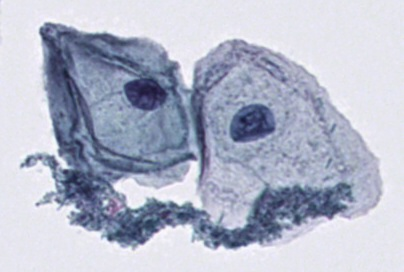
Papanicolaou-stained urine cytology from a healthy person.
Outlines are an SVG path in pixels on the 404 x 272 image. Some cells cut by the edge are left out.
1. Superficial squamous epithelial cell: d="M42 25V80L58 142V154L62 160L78 171L100 176L108 182L131 178L147 188H163L185 177L193 164L202 158L196 94L184 83L182 68L170 59L166 50L158 42L148 38H120L104 32H80L54 22Z"
2. Superficial squamous epithelial cell: d="M197 63L188 109L200 153L198 195L210 226L207 238L209 245L239 248L244 244H282L322 220L360 218L379 202L382 196V179L376 156L333 107L327 91L310 72L284 58L282 54L238 38L222 42Z"
In this view: 2 superficial squamous cells.